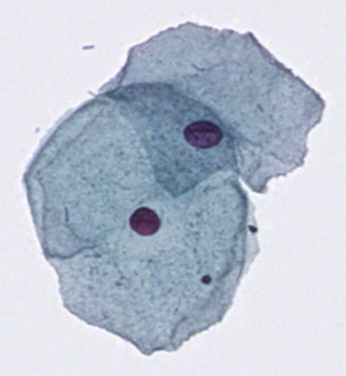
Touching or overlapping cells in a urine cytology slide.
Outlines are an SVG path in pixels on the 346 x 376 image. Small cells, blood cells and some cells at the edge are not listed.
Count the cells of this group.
In this view: 2 superficial squamous cells.
Superficial squamous cell at d="M133 47L124 67L105 84L101 96L112 103L134 128L149 158L153 174L162 187L173 194H185L216 172H233L253 191L261 194L267 190L271 178L285 175L305 162L308 131L321 120L325 102L299 76L269 54L252 33L218 30L200 24H183L155 34L147 42Z"
Superficial squamous cell at d="M139 82L105 89L95 99L63 115L27 164L23 174V186L27 192L41 249L47 262L59 275V288L66 308L83 322L117 334L145 354H154L159 350L181 348L188 339L217 324L227 314L244 272L259 251V229L253 216L251 201L241 184L235 142L220 119L197 100L172 86L157 82Z"